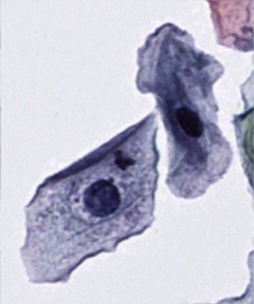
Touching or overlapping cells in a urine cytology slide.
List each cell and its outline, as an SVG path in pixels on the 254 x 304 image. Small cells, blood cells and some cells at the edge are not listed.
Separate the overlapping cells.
2 superficial squamous cells.
Superficial squamous cell at d="M170 22L159 26L138 50L139 72L135 84L140 92L155 97L157 111L163 120L167 136V188L181 198H198L225 174L233 158L231 144L219 127V108L213 96V86L223 76L225 68L215 57L201 52L194 45L189 33Z"
Superficial squamous cell at d="M155 115H148L69 168L53 174L39 184L25 210L27 234L21 248V259L30 281L35 284L66 282L83 260L114 251L122 241L151 226L155 216V190L159 184V120Z"